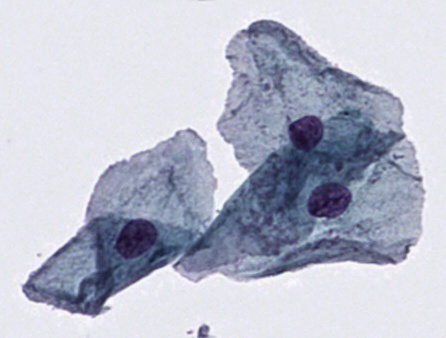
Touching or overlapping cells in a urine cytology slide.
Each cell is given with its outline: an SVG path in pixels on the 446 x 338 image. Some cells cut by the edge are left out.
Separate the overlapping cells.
In this view: 3 superficial squamous cells.
- d="M233 35L225 50V57L233 68V83L225 100V111L217 122L220 136L228 140L235 149L237 163L248 171L271 179L290 202L301 200L316 185H344L355 181L371 163L387 154L402 140L403 104L398 98L377 85L363 82L331 65L285 26L276 21H259Z": superficial squamous epithelial cell
- d="M414 146L403 135L357 131L348 135L331 133L312 149L289 147L277 152L253 171L225 201L206 232L190 244L173 267L179 275L195 283L212 275H224L231 280L248 283L297 271L317 263H401L423 235L425 187Z": superficial squamous epithelial cell
- d="M204 138L197 131L183 129L167 141L140 151L127 160L113 163L105 170L89 199L87 223L27 280L23 288L30 299L49 303L66 311L99 315L106 310L107 302L112 296L151 271L171 265L193 247L206 232L215 215L217 181L207 157Z": superficial squamous epithelial cell